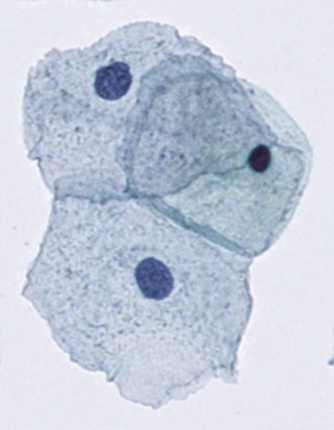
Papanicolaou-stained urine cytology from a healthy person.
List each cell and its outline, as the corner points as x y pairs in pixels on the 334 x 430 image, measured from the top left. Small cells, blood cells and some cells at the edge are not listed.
- [235 72 198 40 180 36 170 25 138 21 115 29 87 49 53 49 27 76 23 97 23 139 27 155 37 163 46 185 58 197 75 197 89 201 108 201 119 197 165 197 197 175 219 170 228 158 234 129 243 111 241 97 235 88 239 81]: superficial squamous epithelial cell
- [167 63 141 81 137 113 119 150 119 161 127 176 127 193 159 215 211 242 248 257 256 257 270 248 285 231 299 205 311 170 311 145 283 107 261 88 245 82 233 73 197 61]: superficial squamous epithelial cell
- [56 194 49 213 47 231 39 254 27 271 23 293 48 323 58 346 79 367 103 373 116 384 119 393 127 400 153 409 159 409 171 401 184 400 213 377 219 377 227 383 237 383 237 351 253 312 253 297 249 290 249 268 253 255 245 249 231 247 213 231 189 223 172 212 164 200 157 197 140 197 130 191 110 191 95 183 71 185]: superficial squamous epithelial cell
Cells identified: 3 superficial squamous cells.